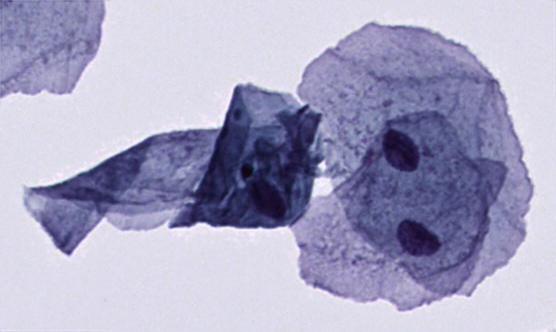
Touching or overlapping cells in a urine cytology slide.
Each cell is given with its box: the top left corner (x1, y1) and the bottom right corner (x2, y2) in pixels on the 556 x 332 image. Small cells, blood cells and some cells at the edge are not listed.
Superficial squamous epithelial cell at x1=296, y1=24, x2=534, y2=295
Superficial squamous epithelial cell at x1=168, y1=82, x2=318, y2=228
Superficial squamous epithelial cell at x1=21, y1=123, x2=323, y2=257
Superficial squamous epithelial cell at x1=283, y1=106, x2=510, y2=314
4 superficial squamous cells.